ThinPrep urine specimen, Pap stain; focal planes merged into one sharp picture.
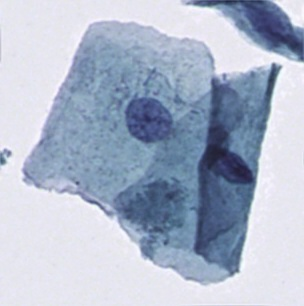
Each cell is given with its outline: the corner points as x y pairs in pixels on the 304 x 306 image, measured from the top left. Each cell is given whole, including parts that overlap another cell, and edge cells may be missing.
- [103 20 91 22 81 38 51 104 41 140 24 163 26 185 29 187 51 189 60 194 77 193 85 202 98 205 107 216 115 219 124 210 131 208 138 195 146 195 154 182 162 181 176 187 201 177 229 153 233 139 221 120 223 87 215 55 205 43 174 38 154 28]: superficial squamous epithelial cell
- [280 63 269 61 245 72 215 74 208 93 163 131 156 157 144 177 117 197 120 224 132 242 141 249 141 255 147 260 153 260 157 267 173 269 184 279 207 285 225 282 240 273 245 234 258 179 259 156 273 108 273 90 281 71]: superficial squamous epithelial cell
2 superficial squamous cells.